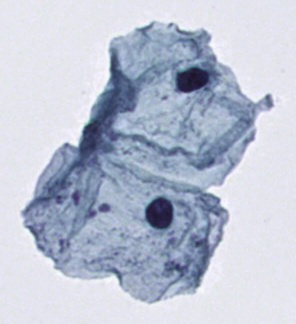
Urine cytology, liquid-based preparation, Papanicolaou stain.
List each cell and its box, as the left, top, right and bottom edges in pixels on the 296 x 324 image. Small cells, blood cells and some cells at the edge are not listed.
Superficial squamous cells: left=80, top=22, right=274, bottom=190; left=22, top=136, right=230, bottom=304
2 superficial squamous cells.